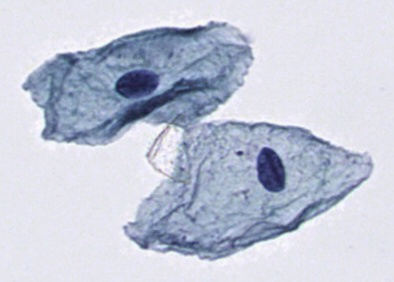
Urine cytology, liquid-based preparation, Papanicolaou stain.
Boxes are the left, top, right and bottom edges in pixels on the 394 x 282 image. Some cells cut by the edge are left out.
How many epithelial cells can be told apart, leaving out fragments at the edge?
In this view: 2 superficial squamous cells.
Superficial squamous cells: left=23, top=21, right=253, bottom=145; left=124, top=121, right=373, bottom=261